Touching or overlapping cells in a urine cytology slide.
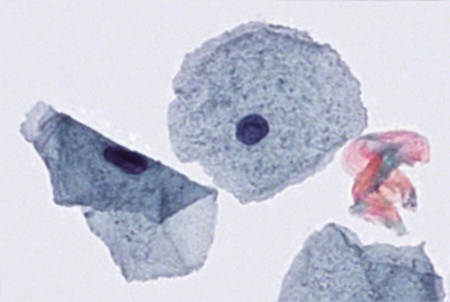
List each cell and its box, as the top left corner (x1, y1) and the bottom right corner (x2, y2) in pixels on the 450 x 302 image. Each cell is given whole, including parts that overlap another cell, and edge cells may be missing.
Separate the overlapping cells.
2 superficial squamous cells.
1. Superficial squamous epithelial cell: x1=167, y1=21, x2=367, y2=203
2. Superficial squamous epithelial cell: x1=21, y1=103, x2=217, y2=281